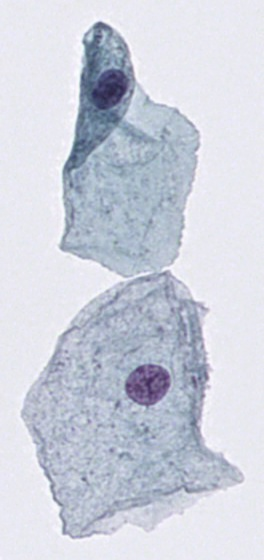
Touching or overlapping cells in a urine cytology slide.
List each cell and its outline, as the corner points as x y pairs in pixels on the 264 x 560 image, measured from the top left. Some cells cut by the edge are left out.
- [101 22 88 28 84 34 80 105 71 150 64 163 64 216 60 247 64 255 102 264 118 278 127 280 137 275 160 273 177 261 184 235 183 217 196 181 202 137 189 121 176 112 153 103 145 95 135 79 128 40 123 33 108 23]: superficial squamous cell
- [169 272 136 276 112 286 90 300 60 334 53 356 26 395 22 406 22 418 36 442 38 462 50 483 50 494 60 508 62 532 71 538 113 534 122 526 135 526 144 531 152 531 169 516 191 509 200 496 224 490 244 480 244 474 205 445 202 438 200 421 204 397 210 383 210 365 202 332 203 320 208 311 204 305 194 301 190 296 190 290]: superficial squamous cell
2 superficial squamous cells.